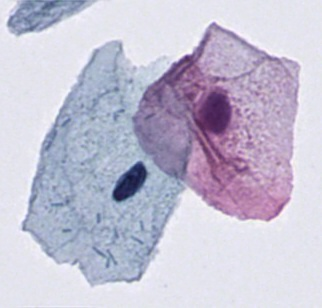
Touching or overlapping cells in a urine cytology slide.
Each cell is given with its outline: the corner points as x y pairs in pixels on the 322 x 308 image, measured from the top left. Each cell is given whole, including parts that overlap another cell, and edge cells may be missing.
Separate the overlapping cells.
Cells identified: 2 superficial squamous cells.
- [210 24 190 55 174 61 145 88 133 119 135 136 143 152 157 168 181 180 215 210 238 220 267 222 278 217 293 191 293 126 299 108 301 69 295 60 269 56 231 30]: superficial squamous cell
- [119 40 103 43 92 54 73 90 67 94 57 120 43 139 29 195 29 207 23 220 23 230 35 238 48 257 59 263 77 265 83 276 94 286 110 282 136 282 142 277 157 254 159 240 167 222 179 206 199 141 199 130 193 116 195 92 185 70 165 58 146 66 133 66]: superficial squamous cell